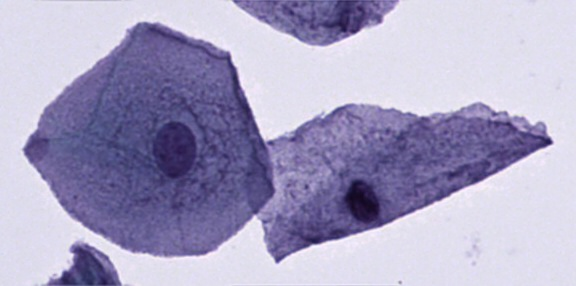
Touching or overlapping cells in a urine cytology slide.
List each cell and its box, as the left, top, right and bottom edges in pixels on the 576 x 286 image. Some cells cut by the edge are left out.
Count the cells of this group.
In this view: 2 superficial squamous cells.
Superficial squamous cells: left=24, top=23, right=274, bottom=257; left=244, top=103, right=552, bottom=261